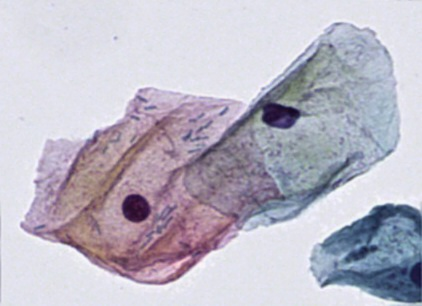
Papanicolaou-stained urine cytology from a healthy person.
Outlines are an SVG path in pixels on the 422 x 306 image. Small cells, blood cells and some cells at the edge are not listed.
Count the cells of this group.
Cells identified: 2 superficial squamous cells.
- d="M379 37L369 29H361L344 21L329 25L289 65L282 76L257 97L247 112L190 161L185 170V186L191 196L231 218L245 230L256 231L261 227L293 220L315 201L327 197L385 159L398 145L401 120L391 55L382 46Z": superficial squamous cell
- d="M145 87L127 103L122 120L111 127L95 131L84 142L77 143L71 139L47 141L37 165L35 199L23 217L21 227L30 235L45 241L77 249L101 269L145 285H169L192 270L205 256L234 239L243 225L263 213L276 200L279 189L262 159L254 122L240 102L235 99L169 93Z": superficial squamous cell